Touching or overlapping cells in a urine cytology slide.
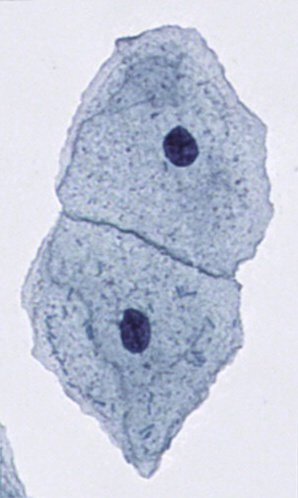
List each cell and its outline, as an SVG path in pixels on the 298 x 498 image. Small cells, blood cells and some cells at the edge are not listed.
- d="M122 37L116 42L110 58L103 63L83 92L79 109L73 117L59 156V172L55 182L57 199L65 215L75 221L111 225L123 233L143 239L177 259H183L206 275L229 279L235 275L241 264L255 255L275 215L271 203V183L265 169L267 129L260 118L240 101L225 77L215 51L198 31L189 27L165 25L149 29L136 37Z": superficial squamous cell
- d="M64 213L40 245L21 289V301L33 327L31 352L39 363L57 375L66 395L100 423L141 477H153L164 453L189 414L207 398L217 376L234 360L245 343L240 309L241 283L233 277L205 271L183 254L155 246L136 233L121 230L107 221Z": superficial squamous cell
2 superficial squamous cells.